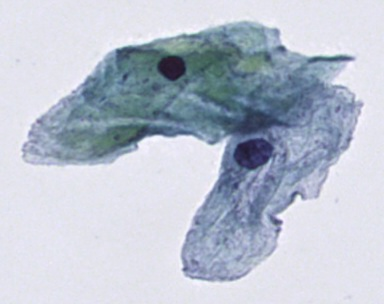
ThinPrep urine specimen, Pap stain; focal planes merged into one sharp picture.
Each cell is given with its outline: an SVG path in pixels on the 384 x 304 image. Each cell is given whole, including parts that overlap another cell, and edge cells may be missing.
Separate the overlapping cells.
2 superficial squamous cells.
- d="M352 60L347 56L312 58L286 50L276 29L258 22H232L192 34L162 38L145 46L118 48L96 66L77 91L62 98L37 119L22 148V158L30 164H108L126 152L130 141L150 134L170 138L189 135L209 144H216L234 134H260L271 126H298L309 119L331 81Z": superficial squamous epithelial cell
- d="M350 89L324 82L312 74H301L280 87L267 84L262 97L243 111L224 145L218 181L195 214L180 253L186 276L206 282H234L274 252L282 230L280 216L284 210L300 198H318L328 172L352 142L360 115V102Z": superficial squamous epithelial cell